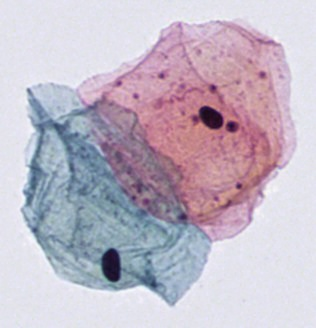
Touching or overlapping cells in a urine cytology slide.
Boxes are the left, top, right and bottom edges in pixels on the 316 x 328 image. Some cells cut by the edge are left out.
1. Superficial squamous epithelial cell: left=76, top=17, right=296, bottom=242
2. Superficial squamous epithelial cell: left=21, top=83, right=211, bottom=307
Cells identified: 2 superficial squamous cells.